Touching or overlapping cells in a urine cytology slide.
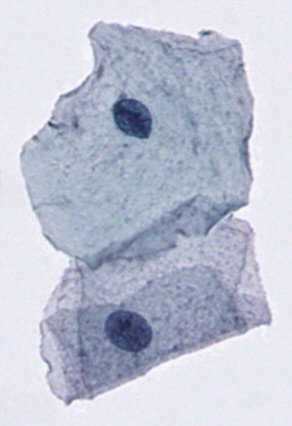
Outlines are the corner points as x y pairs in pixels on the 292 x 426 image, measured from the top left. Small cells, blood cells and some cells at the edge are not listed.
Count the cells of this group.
Cells identified: 2 superficial squamous cells.
- [101 21 90 29 90 41 94 50 92 73 78 89 58 99 47 123 24 145 20 155 20 168 45 237 58 250 87 265 100 265 105 261 120 258 148 261 167 252 183 237 202 236 220 219 236 209 242 209 248 202 252 186 248 139 254 125 254 100 244 69 242 45 234 39 227 39 209 29 197 37]: superficial squamous epithelial cell
- [248 221 230 215 222 203 199 195 176 206 128 240 76 257 48 300 40 325 40 353 48 367 48 384 55 395 68 403 76 399 92 399 141 377 160 363 186 353 200 351 208 345 236 337 255 327 271 324 272 313 262 289 254 252 254 230]: superficial squamous epithelial cell